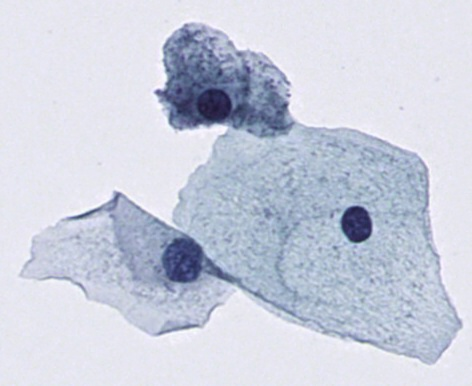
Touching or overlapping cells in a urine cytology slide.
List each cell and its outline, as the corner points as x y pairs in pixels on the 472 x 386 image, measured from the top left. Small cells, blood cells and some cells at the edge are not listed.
1. Superficial squamous epithelial cell: [169 37 164 46 166 83 157 96 164 107 168 123 174 128 183 131 195 127 224 125 261 137 275 137 293 124 288 109 290 83 268 57 254 51 238 51 223 32 201 23 186 23]
2. Superficial squamous epithelial cell: [235 110 228 122 227 136 218 140 208 164 188 179 178 198 173 223 181 231 180 239 185 254 206 273 223 280 280 322 334 341 369 345 387 353 413 359 427 369 433 369 454 345 461 331 461 322 451 306 441 259 435 245 429 202 430 174 416 153 406 146 393 144 359 130 307 130 287 116 266 113 251 106]
3. Superficial squamous epithelial cell: [34 237 30 258 20 273 24 279 65 279 78 285 92 301 115 307 129 322 151 335 167 335 204 327 212 312 232 295 234 290 231 276 208 257 197 239 144 211 122 193 115 193 106 204 84 215 62 219 54 227]
Cells identified: 3 superficial squamous cells.